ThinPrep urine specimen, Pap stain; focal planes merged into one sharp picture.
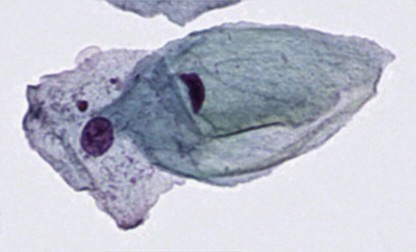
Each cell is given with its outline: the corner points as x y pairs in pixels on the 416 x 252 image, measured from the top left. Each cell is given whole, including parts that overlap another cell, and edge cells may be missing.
Superficial squamous epithelial cell at [394 55 378 42 365 37 325 33 287 24 262 26 240 21 217 25 175 38 140 59 130 71 122 92 93 109 92 117 105 129 137 143 153 164 164 166 174 173 222 186 253 182 270 177 288 161 324 147 342 133 355 116 372 102 380 87 383 70 394 62]
Superficial squamous epithelial cell at [89 46 78 54 74 67 46 74 26 88 26 98 30 106 23 117 22 128 28 146 38 152 69 187 78 192 89 192 100 210 122 229 132 230 145 221 160 196 176 184 176 178 187 177 198 150 200 130 165 59 158 52 127 48 103 51]
In this view: 2 superficial squamous cells.